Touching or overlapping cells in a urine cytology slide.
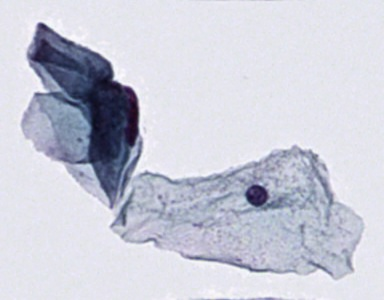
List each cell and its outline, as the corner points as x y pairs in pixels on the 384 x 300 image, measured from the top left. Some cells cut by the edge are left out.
Superficial squamous cell at [36 22 24 52 24 59 51 104 72 117 100 118 116 110 117 73 112 62 49 25]
Superficial squamous cell at [35 94 20 125 25 136 36 150 52 160 64 163 72 176 91 195 102 200 112 210 118 208 128 178 144 146 140 133 140 102 135 91 108 78 94 82 78 93 49 88 46 92]
Superficial squamous cell at [364 224 352 208 335 198 328 170 320 158 306 148 292 146 280 148 260 162 200 178 171 180 155 172 138 173 129 183 124 202 110 222 110 229 125 242 150 244 174 250 192 260 214 260 250 272 324 272 334 279 343 280 354 272 352 258 362 238]
3 superficial squamous cells.